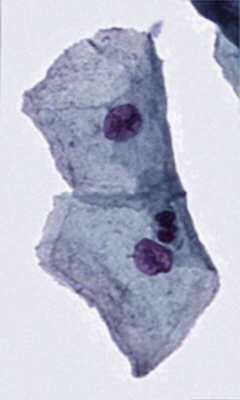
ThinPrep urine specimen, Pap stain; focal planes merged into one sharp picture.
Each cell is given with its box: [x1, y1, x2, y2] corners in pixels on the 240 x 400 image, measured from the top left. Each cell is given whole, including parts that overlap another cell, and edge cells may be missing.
Superficial squamous cells: [22, 28, 184, 212]; [36, 170, 220, 378]
In this view: 2 superficial squamous cells.